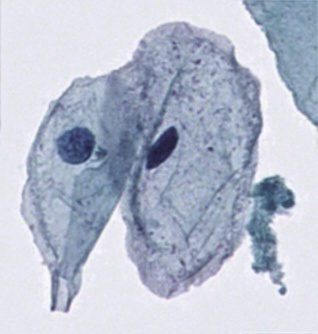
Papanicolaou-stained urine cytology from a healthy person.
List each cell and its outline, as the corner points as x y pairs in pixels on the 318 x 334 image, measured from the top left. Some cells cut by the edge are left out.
Superficial squamous epithelial cell at [182 21 163 23 145 34 136 47 132 60 106 76 105 101 99 119 100 135 109 153 108 171 121 183 119 207 127 223 127 253 146 288 165 299 173 299 195 284 203 283 214 276 243 239 241 215 251 195 251 184 259 159 257 142 263 127 263 115 259 105 259 79 240 66 235 58 232 42 221 34]
Superficial squamous epithelial cell at [126 67 109 75 79 77 73 81 66 92 48 107 47 115 29 151 27 181 21 198 21 215 29 225 51 273 49 307 53 313 65 313 76 297 81 285 83 265 124 193 137 159 139 145 153 122 153 115 136 94 132 73]
2 superficial squamous cells.